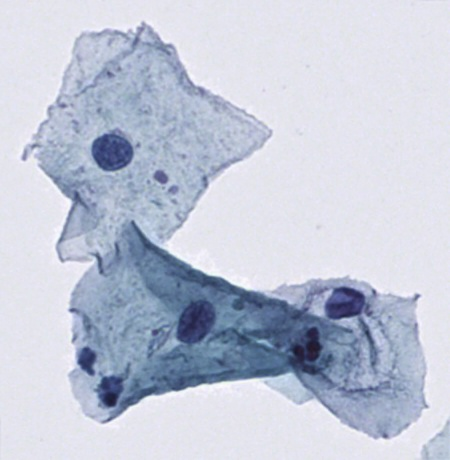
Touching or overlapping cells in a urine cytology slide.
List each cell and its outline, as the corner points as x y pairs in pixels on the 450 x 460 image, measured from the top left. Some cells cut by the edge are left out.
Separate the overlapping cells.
Cells identified: 3 superficial squamous cells.
- [145 22 131 33 111 29 85 32 75 40 73 58 64 72 61 92 30 144 31 157 36 159 44 173 73 204 55 247 58 258 62 261 95 262 104 271 111 269 117 262 139 265 167 244 212 181 237 161 251 156 271 136 270 129 255 117 205 88 195 86 187 76 176 48 161 41 154 29]: superficial squamous cell
- [69 298 69 310 73 319 71 339 78 370 101 382 115 382 117 384 114 391 99 397 77 394 86 414 99 422 109 421 145 396 217 382 276 378 291 372 295 366 290 348 301 327 302 316 273 296 243 290 218 276 199 271 151 243 135 225 121 230 112 255 99 260 84 274]: superficial squamous cell
- [275 289 269 298 267 341 284 354 295 378 346 425 377 440 390 440 414 423 427 404 423 392 427 364 419 339 416 296 377 294 369 284 354 278 317 278]: superficial squamous cell